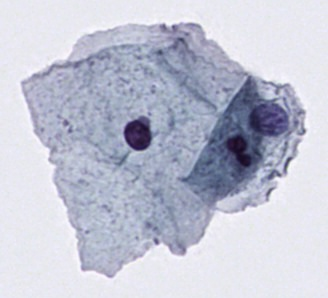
ThinPrep urine specimen, Pap stain; focal planes merged into one sharp picture.
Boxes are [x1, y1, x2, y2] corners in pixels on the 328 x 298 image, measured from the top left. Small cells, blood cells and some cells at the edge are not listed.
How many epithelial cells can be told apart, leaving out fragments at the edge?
In this view: 3 superficial squamous cells.
Superficial squamous cells: [216, 77, 306, 181]; [183, 77, 307, 214]; [22, 23, 262, 277]